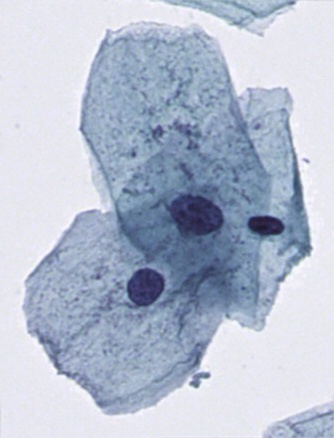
Touching or overlapping cells in a urine cytology slide.
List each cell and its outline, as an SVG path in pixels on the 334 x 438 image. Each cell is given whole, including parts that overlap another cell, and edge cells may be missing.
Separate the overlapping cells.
Cells identified: 3 superficial squamous cells.
1. Superficial squamous cell: d="M110 31L105 35L91 66L81 101L79 123L89 149L93 183L101 199L113 211L129 241L140 248L152 264L178 281H195L207 274L227 271L241 261L257 263L253 221L267 196L265 171L245 123L219 43L197 25L176 27L164 23H132L117 31Z"
2. Superficial squamous cell: d="M275 85L234 91L223 108L139 165L122 179L115 189L117 225L134 250L186 296L204 308L251 331L264 329L284 277L296 264L305 260L313 247V236L305 211L300 163L294 143L289 91L285 87Z"
3. Superficial squamous cell: d="M230 180L190 183L165 195H157L145 189H133L112 211H83L75 217L55 249L27 278L23 312L28 331L41 343L55 368L83 387L102 412L109 415H128L152 406L181 387L200 368L213 335L223 319L239 305L253 300L257 252L254 239L246 227L240 193Z"